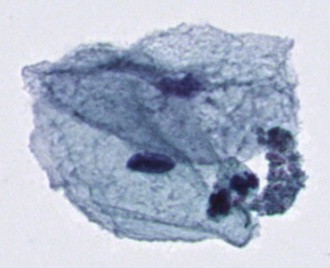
ThinPrep urine specimen, Pap stain; focal planes merged into one sharp picture.
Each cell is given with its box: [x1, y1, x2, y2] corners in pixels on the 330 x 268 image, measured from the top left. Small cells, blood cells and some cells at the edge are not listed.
- [22, 25, 300, 166]: superficial squamous cell
- [29, 41, 260, 247]: superficial squamous cell
2 superficial squamous cells.